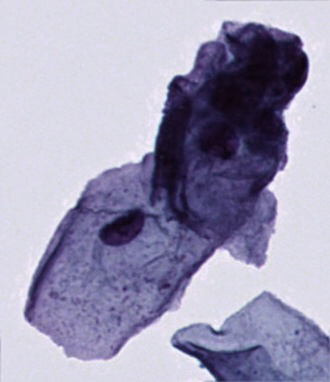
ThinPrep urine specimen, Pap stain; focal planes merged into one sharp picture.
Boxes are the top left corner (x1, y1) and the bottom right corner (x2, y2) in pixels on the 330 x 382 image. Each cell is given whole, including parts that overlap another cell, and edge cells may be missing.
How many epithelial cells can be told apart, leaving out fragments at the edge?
Cells identified: 4 superficial squamous cells.
Superficial squamous cell at x1=200, y1=20, x2=312, y2=149
Superficial squamous cell at x1=145, y1=43, x2=289, y2=267
Superficial squamous cell at x1=23, y1=151, x2=246, y2=361
Superficial squamous cell at x1=171, y1=291, x2=329, y2=381